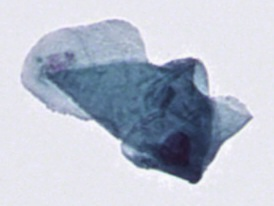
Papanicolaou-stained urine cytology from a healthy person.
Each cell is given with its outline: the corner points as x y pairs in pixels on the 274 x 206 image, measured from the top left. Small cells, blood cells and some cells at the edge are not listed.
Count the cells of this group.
2 superficial squamous cells.
Superficial squamous epithelial cell at [30 51 21 71 21 83 52 111 79 119 95 119 119 139 161 136 177 119 175 101 179 88 178 77 165 65 155 67 147 61 143 39 136 28 127 21 113 19 83 27 58 29 44 36]
Superficial squamous epithelial cell at [107 74 121 108 118 135 122 153 141 169 157 169 191 183 199 183 206 168 215 159 219 147 244 128 251 119 250 111 239 100 233 97 211 97 207 93 209 79 199 59 177 59 161 67 124 67]